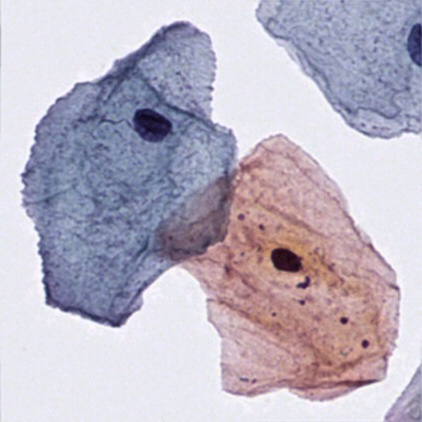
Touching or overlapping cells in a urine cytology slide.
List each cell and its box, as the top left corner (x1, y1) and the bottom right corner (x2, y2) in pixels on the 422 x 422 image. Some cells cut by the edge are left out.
Superficial squamous cells: x1=21, y1=21, x2=239, y2=327; x1=153, y1=135, x2=401, y2=401
2 superficial squamous cells.